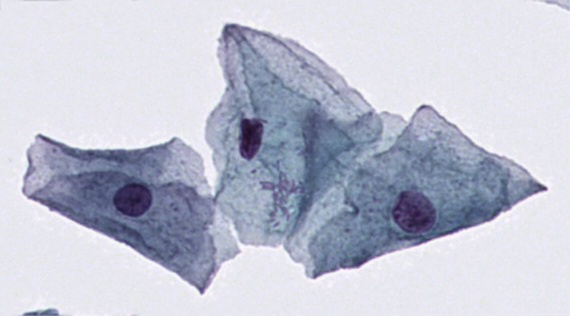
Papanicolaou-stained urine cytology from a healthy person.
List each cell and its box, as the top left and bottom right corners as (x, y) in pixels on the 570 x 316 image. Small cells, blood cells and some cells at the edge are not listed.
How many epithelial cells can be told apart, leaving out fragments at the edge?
Cells identified: 3 superficial squamous cells.
- (205, 24), (388, 246): superficial squamous epithelial cell
- (285, 103), (548, 281): superficial squamous epithelial cell
- (23, 136), (239, 292): superficial squamous epithelial cell